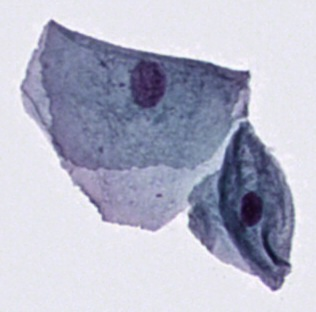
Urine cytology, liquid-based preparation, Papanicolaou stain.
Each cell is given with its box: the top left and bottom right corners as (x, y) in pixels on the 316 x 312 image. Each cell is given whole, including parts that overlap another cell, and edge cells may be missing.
- (20, 20), (250, 230): superficial squamous epithelial cell
- (188, 120), (296, 290): superficial squamous epithelial cell
Cells identified: 2 superficial squamous cells.